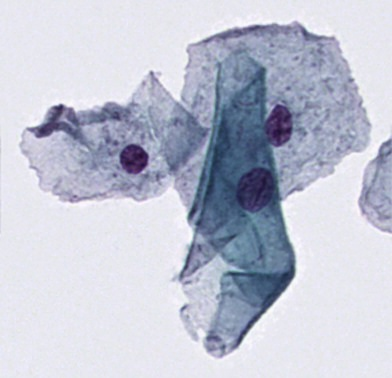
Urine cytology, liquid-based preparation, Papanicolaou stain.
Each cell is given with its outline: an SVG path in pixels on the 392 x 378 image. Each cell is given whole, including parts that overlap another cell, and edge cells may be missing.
Superficial squamous epithelial cell at d="M334 39L313 38L295 19L212 35L186 47L184 76L163 134V152L181 205L201 235L207 237L251 219L282 198L327 178L341 159L361 154L367 149L371 135L370 123L343 50Z"
Superficial squamous epithelial cell at d="M208 134L188 111L176 103L158 75L149 73L143 78L127 105L106 103L82 111L62 105L50 108L40 124L22 131L20 149L38 175L40 189L66 203L104 199L144 201L166 193L176 183L178 175L199 160L208 141Z"
Superficial squamous epithelial cell at d="M246 50L228 53L217 62L214 119L205 154L204 172L191 213L195 241L180 281L181 288L186 293L180 317L189 323L204 347L225 358L245 342L290 285L298 265L274 151L264 72L257 57Z"
In this view: 3 superficial squamous cells.